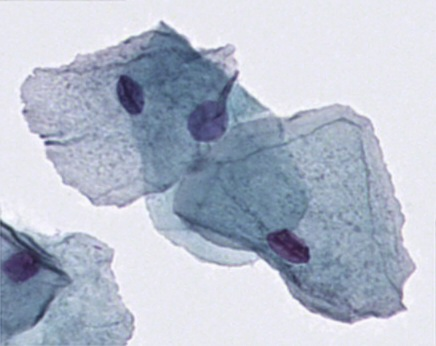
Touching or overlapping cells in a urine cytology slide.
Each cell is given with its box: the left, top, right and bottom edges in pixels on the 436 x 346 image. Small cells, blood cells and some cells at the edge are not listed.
1. Superficial squamous cell: left=20, top=23, right=238, bottom=207
2. Superficial squamous cell: left=121, top=20, right=308, bottom=268
3. Superficial squamous cell: left=175, top=103, right=414, bottom=326
4. Superficial squamous cell: left=0, top=223, right=136, bottom=345
Cells identified: 4 superficial squamous cells.